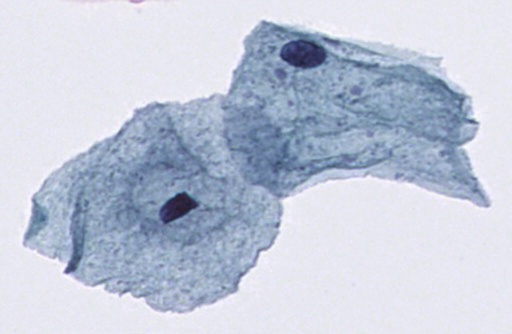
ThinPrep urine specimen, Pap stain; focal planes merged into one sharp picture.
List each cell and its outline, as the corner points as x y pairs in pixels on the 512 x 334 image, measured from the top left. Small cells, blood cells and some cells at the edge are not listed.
Superficial squamous cell at [251 30 244 41 242 59 232 75 230 93 222 102 226 142 235 165 249 182 284 199 328 181 373 177 411 183 435 193 472 201 480 207 489 206 489 197 475 177 469 157 462 147 478 132 478 122 472 114 472 102 462 89 446 78 438 57 420 55 412 50 382 43 334 39 309 29 263 21]
Superficial squamous cell at [284 137 279 127 262 109 222 95 198 97 186 103 170 101 144 105 117 134 73 157 49 176 32 198 32 214 23 237 23 245 41 255 59 260 69 276 82 283 102 285 108 293 132 295 143 299 155 311 190 313 202 305 216 303 233 294 261 253 278 236 284 214 282 195 286 186 288 160]
Cells identified: 2 superficial squamous cells.